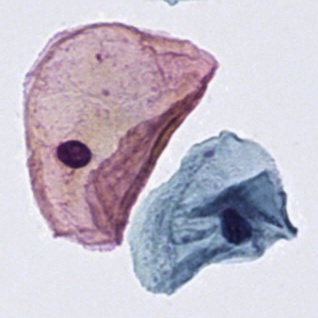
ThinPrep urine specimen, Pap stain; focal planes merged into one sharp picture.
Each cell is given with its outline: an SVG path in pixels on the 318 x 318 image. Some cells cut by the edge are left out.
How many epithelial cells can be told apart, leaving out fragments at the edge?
2 superficial squamous cells.
1. Superficial squamous epithelial cell: d="M87 23L54 34L25 76V165L33 198L52 233L61 239L75 241L86 249L111 251L123 243V232L129 213L145 189L156 161L176 128L207 91V85L219 65L216 58L187 39H178L161 31H146L123 23Z"
2. Superficial squamous epithelial cell: d="M259 144L230 131H223L209 140L196 143L187 151L175 175L147 195L131 221L127 236L135 275L146 290L158 295H171L207 265L227 261H255L273 244L291 241L296 237L297 231L288 219L287 193L281 184L279 171L270 155Z"